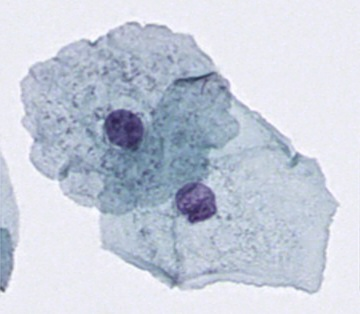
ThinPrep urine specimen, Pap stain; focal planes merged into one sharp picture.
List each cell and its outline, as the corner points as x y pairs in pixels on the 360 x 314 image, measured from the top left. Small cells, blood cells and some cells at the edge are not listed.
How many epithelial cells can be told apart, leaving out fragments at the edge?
2 superficial squamous cells.
Superficial squamous epithelial cell at [184 33 170 31 162 25 140 25 131 21 110 30 95 41 85 39 66 45 52 59 36 64 23 78 20 88 24 106 22 123 34 140 30 151 31 163 40 172 56 180 74 203 84 207 96 207 104 213 126 213 135 207 160 203 180 187 200 181 208 169 210 151 225 145 233 137 236 126 230 113 232 94 229 85 217 73 212 59]
Superficial squamous epithelial cell at [172 85 153 113 147 136 116 163 100 193 98 207 102 212 100 241 103 247 130 265 143 269 167 286 192 291 204 289 212 283 232 281 254 287 292 287 309 295 318 293 322 287 326 267 330 223 338 209 338 202 327 191 320 165 312 158 298 154 288 137 272 127 265 118 236 100 228 81 217 73 186 79]